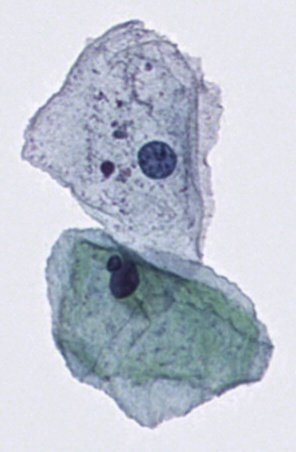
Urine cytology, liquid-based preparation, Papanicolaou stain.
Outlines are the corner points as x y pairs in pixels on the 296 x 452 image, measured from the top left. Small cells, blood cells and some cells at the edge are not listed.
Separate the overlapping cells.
2 superficial squamous cells.
- [130 20 112 26 102 36 86 44 60 90 30 118 24 132 22 157 68 189 86 214 112 236 125 256 162 272 183 275 202 261 206 233 214 213 212 173 207 157 220 132 222 95 218 84 204 79 202 64 198 59 185 54 166 36 148 29 138 20]: superficial squamous epithelial cell
- [57 239 46 264 54 343 74 378 100 388 112 396 124 414 144 428 156 428 158 424 188 414 202 403 234 387 257 382 263 378 274 354 272 340 266 326 258 320 252 300 234 283 204 264 188 264 175 258 144 260 114 241 104 230 94 226 66 230]: superficial squamous epithelial cell